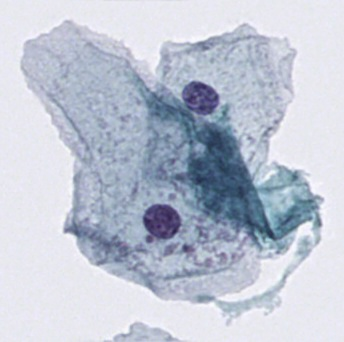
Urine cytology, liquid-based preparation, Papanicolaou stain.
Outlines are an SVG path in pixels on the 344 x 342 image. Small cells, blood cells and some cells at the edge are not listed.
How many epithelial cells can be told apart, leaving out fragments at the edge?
Cells identified: 2 superficial squamous cells.
- d="M240 26L232 33H225L202 43L164 45L158 67V86L148 100L145 175L147 182L155 190L174 195L201 211L218 216L229 225L248 229L252 221L257 186L269 168L271 137L293 98L297 48L287 36L267 38L256 30Z": superficial squamous epithelial cell
- d="M27 41L22 53V69L27 85L43 103L58 133L76 159L72 207L64 221V229L75 237L82 255L108 273L138 283L169 301L210 303L222 295L250 287L260 273V238L268 225V218L262 199L254 189L248 169L242 161L240 147L230 131L197 122L186 105L166 91L145 65L138 63L127 48L108 36L67 21L47 34Z": superficial squamous epithelial cell